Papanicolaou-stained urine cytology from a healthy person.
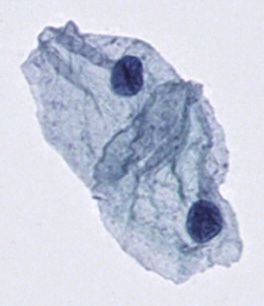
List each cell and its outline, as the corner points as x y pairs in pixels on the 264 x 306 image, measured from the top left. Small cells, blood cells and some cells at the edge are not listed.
1. Superficial squamous cell: [70 21 62 27 46 27 38 37 37 47 22 67 22 73 34 95 38 123 43 136 66 159 74 173 86 181 98 195 122 179 134 175 140 167 168 160 182 147 190 125 190 109 202 97 202 86 199 83 182 81 175 70 145 41 105 33 83 33]
2. Superficial squamous cell: [194 81 176 81 157 90 132 123 108 143 92 182 104 227 132 259 173 283 185 283 190 277 213 267 230 267 244 252 236 213 220 191 230 170 230 153 226 137 214 115 213 107 204 95 202 85]
Cells identified: 2 superficial squamous cells.